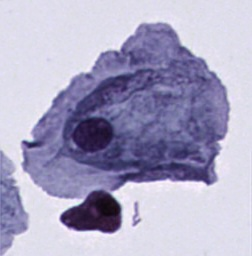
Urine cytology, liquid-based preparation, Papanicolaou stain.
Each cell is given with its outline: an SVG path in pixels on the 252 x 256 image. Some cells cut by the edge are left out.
- d="M170 26L159 22L141 26L126 40L121 50L103 58L99 70L76 76L35 126L30 139L22 146V164L34 182L49 195L88 200L93 196L112 194L128 180H191L212 184L217 180L214 164L220 152L221 140L228 130L230 111L226 90L203 59L185 49Z": superficial squamous cell
- d="M122 204L112 194L96 190L86 196L78 206L68 208L60 220L70 230H96L114 234L122 227Z": superficial squamous cell
In this view: 2 superficial squamous cells.